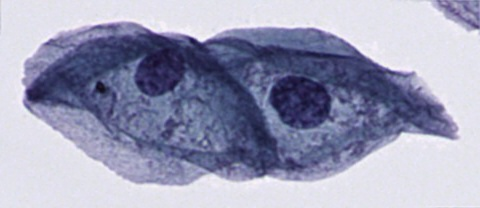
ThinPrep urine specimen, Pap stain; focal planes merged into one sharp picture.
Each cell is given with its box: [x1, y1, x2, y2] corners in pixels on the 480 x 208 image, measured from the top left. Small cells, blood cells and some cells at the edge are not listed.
Superficial squamous cells: [22, 20, 285, 186]; [24, 22, 276, 186]; [192, 28, 460, 182]
In this view: 3 superficial squamous cells.